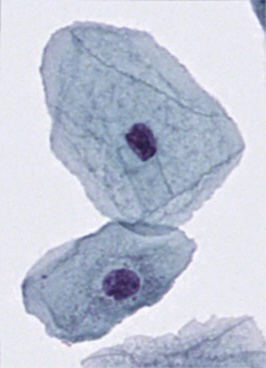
Touching or overlapping cells in a urine cytology slide.
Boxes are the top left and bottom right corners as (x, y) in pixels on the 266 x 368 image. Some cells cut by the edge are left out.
Superficial squamous cell at (41, 22), (245, 236)
Superficial squamous cell at (21, 220), (197, 344)
In this view: 2 superficial squamous cells.